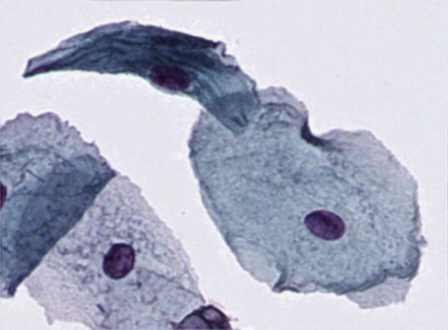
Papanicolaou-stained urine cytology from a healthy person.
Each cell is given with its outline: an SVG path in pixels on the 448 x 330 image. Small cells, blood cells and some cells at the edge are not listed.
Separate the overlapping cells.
Cells identified: 4 superficial squamous cells.
1. Superficial squamous cell: d="M24 69L26 77L53 71H91L105 75L140 77L166 95L195 100L208 113L235 131L246 129L260 109V93L254 79L240 69L222 41L133 21L108 23L81 35L66 38L54 50L30 60Z"
2. Superficial squamous cell: d="M52 111L42 115L21 113L6 121L0 132V177L4 185L2 294L6 299L15 293L18 285L52 248L80 223L115 176L114 169L105 162L97 147L86 141L76 127L62 121Z"
3. Superficial squamous cell: d="M199 116L188 138V155L198 179L200 197L208 215L247 272L267 284L274 293H332L344 295L361 307H384L403 300L410 288V282L418 272L426 245L418 207V187L409 172L372 133L362 129H333L314 135L308 127L305 106L282 87H271L255 94L224 99Z"
4. Superficial squamous cell: d="M2 209L3 295L10 297L17 285L24 281L27 291L43 307L51 323L88 329H219L229 326L228 318L222 309L204 302L198 288V277L182 243L147 204L137 184L116 173L94 144L86 143L76 153L60 160L35 186L14 191Z"